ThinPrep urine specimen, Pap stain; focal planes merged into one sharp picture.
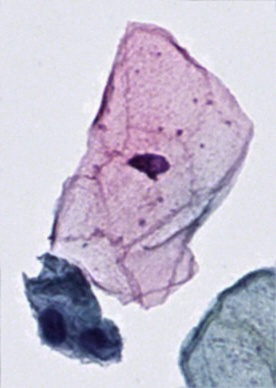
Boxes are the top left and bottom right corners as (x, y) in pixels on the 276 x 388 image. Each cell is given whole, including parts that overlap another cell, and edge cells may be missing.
Urothelial cell: (70, 318), (124, 366)
Superficial squamous cells: (44, 22), (254, 308); (24, 254), (102, 356); (178, 268), (275, 387)
In this view: 3 superficial squamous cells and 1 urothelial cell.